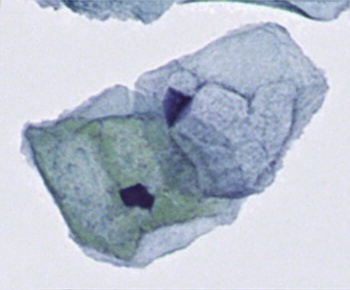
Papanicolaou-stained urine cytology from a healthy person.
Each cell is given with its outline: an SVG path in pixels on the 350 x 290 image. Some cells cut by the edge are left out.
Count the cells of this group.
Cells identified: 2 superficial squamous cells.
1. Superficial squamous cell: d="M279 23H256L237 27L201 51L173 59L160 68L143 74L135 81L131 93L132 119L154 151L164 182L178 193L243 199L267 188L273 183L288 149L323 103L328 89L327 79L320 68L304 56L291 35Z"
2. Superficial squamous cell: d="M115 85L51 121L27 123L23 128L21 150L26 160L40 173L53 195L73 241L87 256L118 267L142 269L163 255L181 250L211 229L235 221L241 209V202L251 191L235 159L234 151L224 136L207 121L194 115L169 121L157 108L138 99L126 87Z"